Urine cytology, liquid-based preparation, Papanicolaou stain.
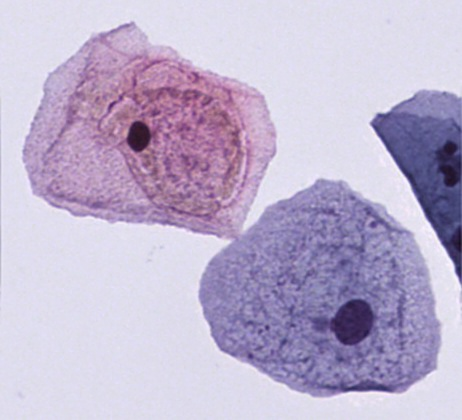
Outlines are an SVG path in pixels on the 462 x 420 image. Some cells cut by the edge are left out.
1. Superficial squamous epithelial cell: d="M92 35L45 80L43 98L23 147L24 164L35 195L75 216H95L108 222L163 224L226 240L237 238L243 230L247 213L277 149L274 124L262 94L243 82L193 66L169 46L151 45L141 28L133 22Z"
2. Superficial squamous epithelial cell: d="M209 260L199 284V302L215 344L225 354L261 370L283 385L317 398H330L343 392L370 390L399 394L437 368L441 347V325L435 314L431 276L413 234L403 228L385 206L365 200L344 182L319 180L313 182L309 188L285 200H279L267 208L259 220Z"
2 superficial squamous cells.